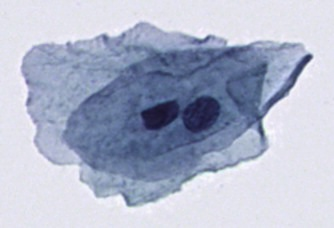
Touching or overlapping cells in a urine cytology slide.
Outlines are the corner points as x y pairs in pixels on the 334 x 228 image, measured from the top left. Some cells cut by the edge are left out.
Superficial squamous epithelial cell at [21 74 29 90 27 110 37 128 35 144 47 160 61 166 79 162 111 174 158 180 181 173 194 153 203 146 231 142 255 126 265 113 267 84 274 80 290 87 309 54 303 45 295 42 279 44 263 40 243 48 231 48 220 36 195 38 181 32 165 32 143 23 116 36 101 34 89 40 77 40 68 44 39 44 26 53 21 64]
Superficial squamous epithelial cell at [267 50 258 45 244 44 175 50 141 60 100 87 74 109 63 133 66 146 80 161 80 180 90 187 98 201 121 197 132 206 171 199 198 176 220 172 267 154 268 141 262 123 264 88 269 63]
2 superficial squamous cells.